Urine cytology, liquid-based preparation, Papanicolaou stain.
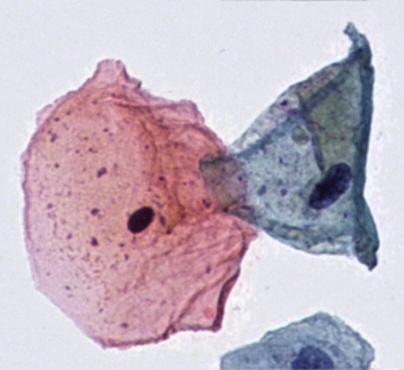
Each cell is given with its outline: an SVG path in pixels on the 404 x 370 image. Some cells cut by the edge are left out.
- d="M350 25L346 31L352 45L344 59L286 89L269 108L258 115L232 145L230 153L220 149L205 156L200 163V174L204 185L222 211L245 219L278 242L313 255L352 257L366 268L376 269L380 241L373 217L362 195L372 125L374 66L372 48L367 39Z": superficial squamous cell
- d="M104 59L80 89L69 92L40 109L36 115V131L20 157V182L24 192L22 226L36 288L66 313L93 342L104 349H132L161 343L179 331H219L224 322L228 295L240 273V261L260 232L258 208L252 199L244 167L227 150L222 139L205 124L194 101H168L156 97L130 75L121 61Z": superficial squamous cell
Cells identified: 2 superficial squamous cells.